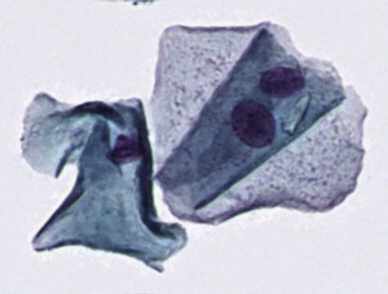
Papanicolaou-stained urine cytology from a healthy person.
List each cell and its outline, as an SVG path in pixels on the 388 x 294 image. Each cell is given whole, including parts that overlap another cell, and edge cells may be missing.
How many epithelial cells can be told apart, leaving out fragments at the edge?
In this view: 4 superficial squamous cells.
Superficial squamous epithelial cell at d="M276 25L248 29L177 25L159 37L153 60V151L160 185L169 203L178 213H195L212 204L239 179L305 133L340 104L342 92L334 69L321 65L298 51L287 34Z"
Superficial squamous epithelial cell at d="M21 114L20 131L26 163L45 179L56 178L68 161L75 158L95 174L99 182L117 187L130 180L150 156L151 143L146 119L139 109L132 106H115L86 100L65 102L40 93L27 103Z"
Superficial squamous epithelial cell at d="M354 89L342 85L339 75L330 63L300 57L289 47L276 27L264 26L219 83L179 143L160 164L158 185L164 203L178 220L203 225H219L241 213L270 207L294 209L304 213L328 212L356 189L358 175L363 167L362 127L366 118V107Z"
Superficial squamous epithelial cell at d="M143 95L131 94L110 101L99 110L87 139L75 187L65 205L38 232L34 243L35 254H49L72 246L105 249L123 259L165 271L168 262L187 248L193 237L192 231L159 214L153 204V136L145 116Z"